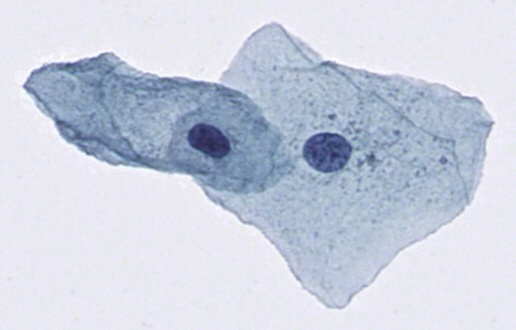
Urine cytology, liquid-based preparation, Papanicolaou stain.
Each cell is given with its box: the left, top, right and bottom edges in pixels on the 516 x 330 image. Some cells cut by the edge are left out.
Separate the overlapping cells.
2 superficial squamous cells.
Superficial squamous cells: left=24, top=53, right=290, bottom=199; left=196, top=23, right=494, bottom=309